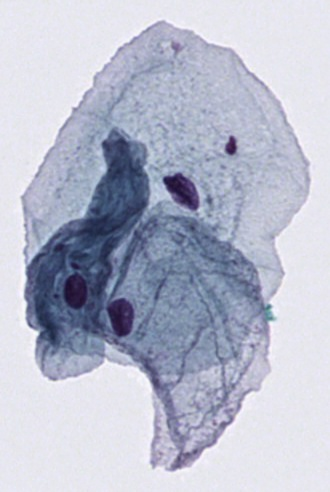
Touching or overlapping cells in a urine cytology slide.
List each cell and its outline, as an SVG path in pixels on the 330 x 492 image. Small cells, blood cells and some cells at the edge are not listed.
Superficial squamous epithelial cell at d="M156 22L117 50L107 66L97 74L91 90L83 96L77 110L61 128L38 175L23 196L27 244L39 247L60 236H68L82 244L113 246L126 239L145 220L177 244L184 260L194 266L205 287L218 295L227 309L258 314L266 309L268 301L275 296L283 280V269L273 243L309 196V163L278 100L257 76L245 68L232 49L208 44L190 31L173 27L163 20Z"
Superficial squamous epithelial cell at d="M91 220H79L67 225L27 262L25 318L28 325L39 332L35 344V360L39 370L53 380L87 373L105 359V306L111 286L115 282L111 249L119 237Z"
Superficial squamous epithelial cell at d="M162 204L147 211L128 237L109 252L105 263L101 298L91 316V328L103 340L105 356L114 364L137 366L148 376L153 385L155 430L151 440L150 460L156 468L180 470L194 463L235 420L246 396L258 389L269 374L273 314L261 294L259 280L251 262L239 250L210 232L175 204Z"
In this view: 3 superficial squamous cells.